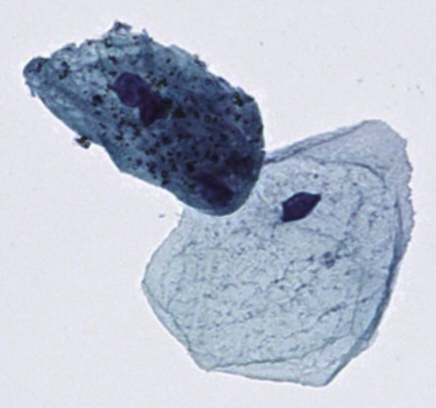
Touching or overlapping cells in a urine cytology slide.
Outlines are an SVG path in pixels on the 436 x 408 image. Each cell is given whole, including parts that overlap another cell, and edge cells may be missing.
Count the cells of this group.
Cells identified: 2 superficial squamous cells.
- d="M24 68V80L31 91L77 133L80 144L104 146L122 172L170 190L194 209L213 216H227L245 203L258 182L266 155L264 126L256 100L222 77L209 73L200 59L182 48L163 46L146 33L136 32L124 22H117L100 38L80 44H68L49 58L33 59Z": superficial squamous epithelial cell
- d="M389 125L379 120H367L324 132L270 152L254 150L242 154L227 173L206 186L198 202L181 216L174 230L148 262L142 280V292L167 331L186 348L198 366L207 372H228L254 380L290 382L320 388L331 381L349 361L372 346L394 292L400 262L406 254L414 228V210L409 187L412 165L408 160L404 138Z": superficial squamous epithelial cell